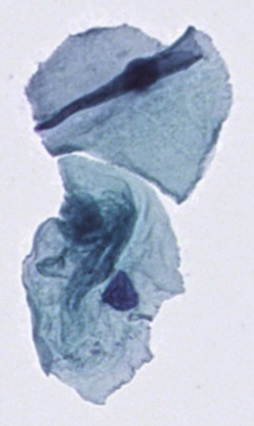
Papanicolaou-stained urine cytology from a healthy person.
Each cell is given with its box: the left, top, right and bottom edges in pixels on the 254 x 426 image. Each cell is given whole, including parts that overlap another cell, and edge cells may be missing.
1. Superficial squamous epithelial cell: left=25, top=25, right=233, bottom=203
2. Superficial squamous epithelial cell: left=23, top=157, right=185, bottom=405
In this view: 2 superficial squamous cells.